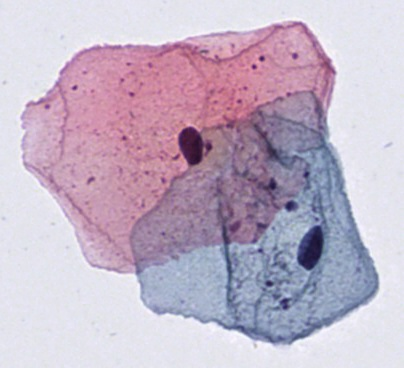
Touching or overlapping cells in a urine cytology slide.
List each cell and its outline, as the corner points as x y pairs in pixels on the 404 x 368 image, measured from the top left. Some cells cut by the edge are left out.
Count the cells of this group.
Cells identified: 2 superficial squamous cells.
1. Superficial squamous epithelial cell: [308 26 302 22 280 22 249 32 216 32 160 46 85 48 63 67 56 84 24 109 22 162 29 173 60 204 90 265 120 274 132 274 138 270 160 266 193 250 233 242 250 244 264 234 278 211 295 203 306 186 307 156 328 142 326 112 336 82 333 62]
2. Superficial squamous epithelial cell: [308 97 282 98 258 107 234 124 208 130 204 134 204 150 199 160 191 169 177 177 158 200 158 204 135 223 130 232 130 244 138 268 140 298 148 309 156 314 174 314 194 318 199 322 216 323 260 342 288 346 346 318 356 308 365 306 376 298 380 288 379 276 352 215 346 196 340 156 328 140 324 122 314 115]